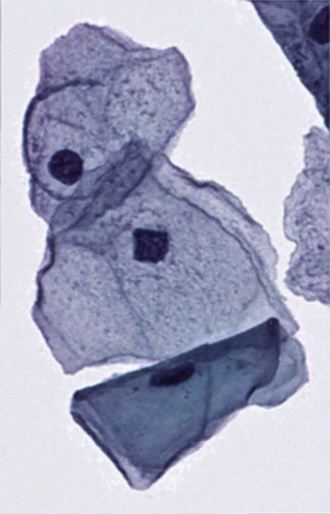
ThinPrep urine specimen, Pap stain; focal planes merged into one sharp picture.
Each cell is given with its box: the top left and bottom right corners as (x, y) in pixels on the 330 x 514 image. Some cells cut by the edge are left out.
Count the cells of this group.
3 superficial squamous cells.
Superficial squamous epithelial cell at (21, 23), (195, 235)
Superficial squamous epithelial cell at (32, 139), (300, 374)
Superficial squamous epithelial cell at (69, 319), (309, 491)